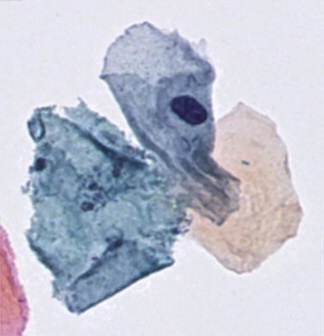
Urine cytology, liquid-based preparation, Papanicolaou stain.
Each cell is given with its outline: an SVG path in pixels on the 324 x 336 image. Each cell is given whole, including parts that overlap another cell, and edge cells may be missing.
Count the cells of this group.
3 superficial squamous cells.
1. Superficial squamous epithelial cell: d="M133 24L108 48L101 78L146 150L169 168L187 177L192 184H203L219 192H226L230 180L210 156L216 138L212 112V84L215 71L207 59L196 54L178 32L159 30L148 22Z"
2. Superficial squamous epithelial cell: d="M238 104L214 124L211 141L207 146L198 148L175 166L184 174L188 184L190 213L186 230L225 269L236 274H248L296 236L302 222V206L294 191L288 151L279 138L271 119L247 105Z"
3. Superficial squamous epithelial cell: d="M42 106L35 110L28 121V132L36 143V150L28 175L27 191L34 213L26 230V241L35 256L54 276V298L64 303L70 312L81 314L133 285L140 278L172 266V244L188 230L196 198V182L174 163L136 148L117 125L84 104L72 106L65 114Z"